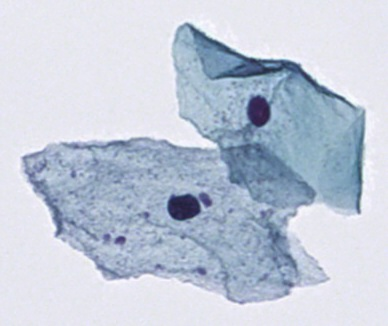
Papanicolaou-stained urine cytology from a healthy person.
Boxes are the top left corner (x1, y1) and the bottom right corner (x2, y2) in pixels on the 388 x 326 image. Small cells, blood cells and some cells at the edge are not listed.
1. Superficial squamous epithelial cell: x1=172, y1=23, x2=366, y2=215
2. Superficial squamous epithelial cell: x1=22, y1=137, x2=330, y2=303
2 superficial squamous cells.